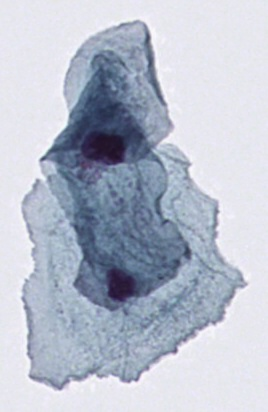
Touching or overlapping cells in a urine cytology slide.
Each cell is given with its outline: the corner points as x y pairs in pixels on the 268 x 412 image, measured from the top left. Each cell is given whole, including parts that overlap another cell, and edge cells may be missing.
1. Superficial squamous cell: [144 22 134 20 98 32 86 40 77 52 64 82 64 96 70 105 70 120 66 130 56 140 57 147 77 148 87 159 111 166 144 158 173 132 174 125 158 84 150 31]
2. Superficial squamous cell: [99 68 91 75 79 101 70 112 67 127 56 136 39 165 79 248 80 260 73 288 81 296 112 311 126 299 142 298 162 288 177 274 180 267 190 262 192 250 172 220 164 218 161 212 161 201 169 186 164 162 153 151 114 78 104 68]
3. Superficial squamous cell: [174 144 166 142 125 163 106 162 90 156 61 161 52 174 36 179 23 198 22 213 33 240 31 257 34 265 22 292 22 307 27 325 26 353 30 361 29 378 45 392 65 393 84 381 93 379 122 380 129 385 138 384 148 371 184 348 203 328 217 325 230 302 242 289 243 280 228 268 218 248 216 205 195 182 189 168 189 156]
3 superficial squamous cells.